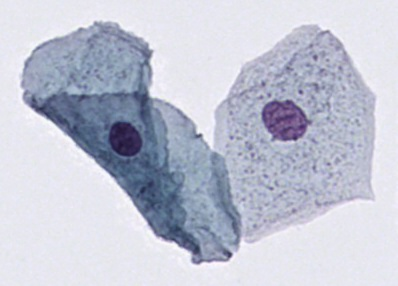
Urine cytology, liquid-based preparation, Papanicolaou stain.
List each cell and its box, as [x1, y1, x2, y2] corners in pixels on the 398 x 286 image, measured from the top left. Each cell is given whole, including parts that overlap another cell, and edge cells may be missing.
- [21, 21, 157, 155]: superficial squamous cell
- [209, 25, 375, 243]: superficial squamous cell
- [69, 93, 241, 265]: superficial squamous cell
Cells identified: 3 superficial squamous cells.